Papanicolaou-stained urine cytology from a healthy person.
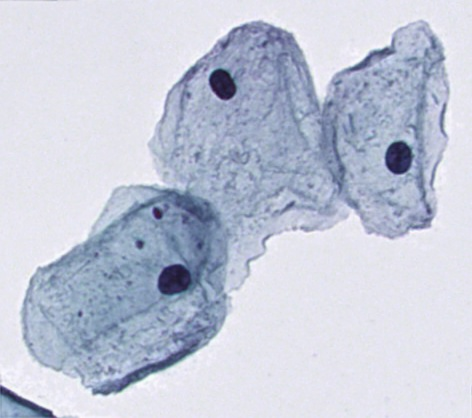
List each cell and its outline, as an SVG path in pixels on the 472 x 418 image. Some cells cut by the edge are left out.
1. Superficial squamous epithelial cell: d="M424 21L412 22L397 29L388 46L373 50L359 64L334 73L328 81L320 113L326 164L334 175L341 197L370 235L398 239L410 231L430 226L438 213L434 175L448 146L444 114L450 97V83L444 45L430 25Z"
2. Superficial squamous epithelial cell: d="M261 21L234 27L203 58L195 62L168 91L164 114L148 145L157 177L175 192L183 211L204 241V272L218 275L222 283L231 289L235 285L230 281L231 267L239 266L247 273L250 263L264 253L266 243L272 235L285 231L308 233L328 229L350 213L344 197L342 168L335 152L332 129L322 113L312 73L300 45L289 32Z"
3. Superficial squamous epithelial cell: d="M204 198L159 185H123L115 190L102 209L90 237L58 260L40 267L30 279L22 303L20 323L23 342L33 358L47 368L78 379L96 395H115L156 371L174 366L212 341L224 325L232 307L226 293L229 287L230 238L218 211Z"
In this view: 3 superficial squamous cells.